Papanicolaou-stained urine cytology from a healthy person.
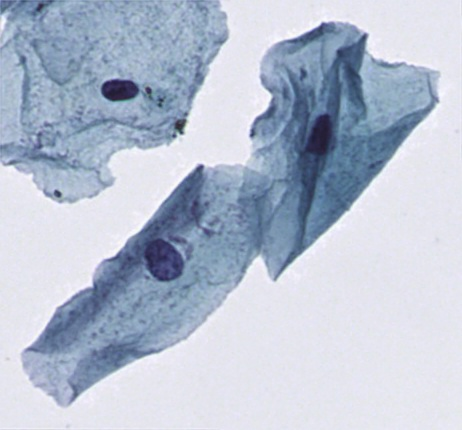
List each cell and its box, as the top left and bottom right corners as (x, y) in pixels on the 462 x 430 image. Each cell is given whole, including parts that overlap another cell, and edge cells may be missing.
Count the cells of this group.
Cells identified: 2 superficial squamous cells.
1. Superficial squamous cell: (243, 23), (439, 279)
2. Superficial squamous cell: (21, 165), (273, 407)